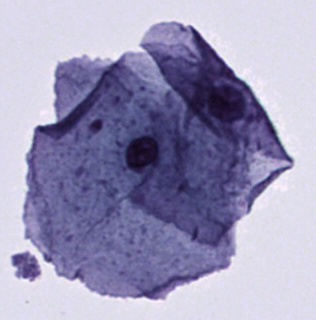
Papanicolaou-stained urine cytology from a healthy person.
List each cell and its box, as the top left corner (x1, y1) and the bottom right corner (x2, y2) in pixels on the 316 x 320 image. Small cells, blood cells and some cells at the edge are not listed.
1. Superficial squamous epithelial cell: x1=130, y1=22, x2=296, y2=240
2. Superficial squamous epithelial cell: x1=21, y1=51, x2=240, y2=302
In this view: 2 superficial squamous cells.